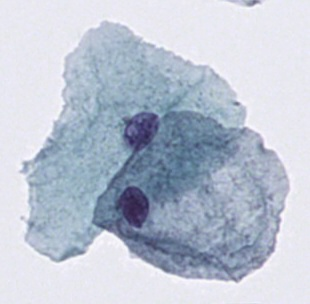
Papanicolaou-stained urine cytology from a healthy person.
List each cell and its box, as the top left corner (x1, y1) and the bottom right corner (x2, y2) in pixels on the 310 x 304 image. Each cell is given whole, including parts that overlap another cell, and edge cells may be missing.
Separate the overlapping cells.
2 superficial squamous cells.
Superficial squamous cells: x1=25, y1=22, x2=247, y2=262; x1=93, y1=110, x2=289, y2=282